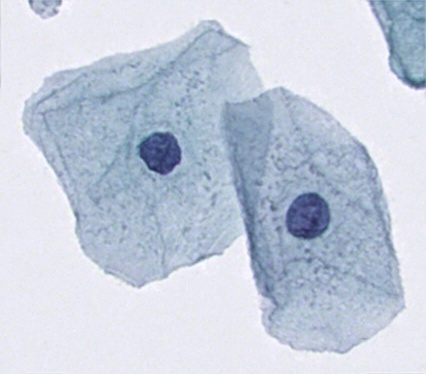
Touching or overlapping cells in a urine cytology slide.
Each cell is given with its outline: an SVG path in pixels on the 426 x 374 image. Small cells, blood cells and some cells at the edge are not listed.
Superficial squamous cell at d="M215 20L201 21L183 37L158 47L121 53L99 59L79 69L53 73L32 94L23 110L24 131L36 142L69 197L75 215V233L82 249L104 272L132 287H143L151 281L165 279L175 269L222 253L241 235L245 213L254 204L265 175L273 142V106L262 79L251 63L248 47L231 37L221 23Z"
Superficial squamous cell at d="M229 104L221 116V135L230 158L253 279L261 295V321L265 331L299 351L345 353L372 338L398 314L405 303L399 262L391 241L389 208L377 169L367 149L329 113L288 89L273 88L249 101Z"
Cells identified: 2 superficial squamous cells.